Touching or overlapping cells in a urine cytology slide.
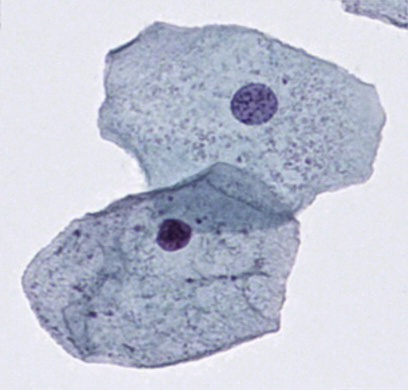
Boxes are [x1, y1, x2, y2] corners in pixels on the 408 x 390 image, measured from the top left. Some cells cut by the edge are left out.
Superficial squamous cells: [98, 21, 386, 233]; [22, 163, 300, 369]
Cells identified: 2 superficial squamous cells.